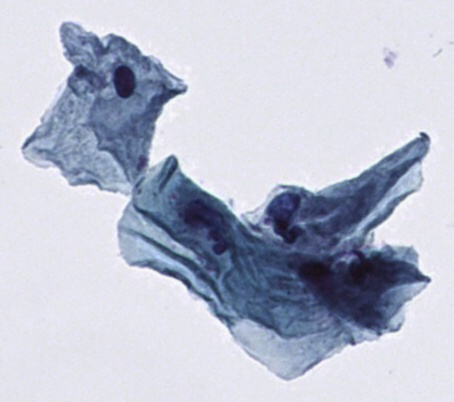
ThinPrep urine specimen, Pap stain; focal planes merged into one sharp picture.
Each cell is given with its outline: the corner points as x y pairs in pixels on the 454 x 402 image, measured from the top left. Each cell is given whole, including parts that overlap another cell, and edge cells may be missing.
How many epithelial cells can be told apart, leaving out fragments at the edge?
In this view: 4 superficial squamous cells.
Superficial squamous epithelial cell at [67 21 61 27 61 40 65 56 75 65 73 73 69 76 64 93 45 111 40 125 21 147 21 153 33 165 57 167 75 187 91 185 103 191 131 195 147 175 157 119 173 97 179 97 186 92 187 84 169 74 155 57 143 54 127 39 114 33 97 37 77 23]
Superficial squamous epithelial cell at [428 134 419 135 410 145 363 170 344 185 331 190 306 191 285 186 257 202 244 216 242 224 258 233 274 250 304 259 336 259 366 249 369 235 421 186 423 163 432 149]
Superficial squamous epithelial cell at [138 182 117 224 117 243 121 257 133 267 151 269 184 282 189 293 204 302 212 314 227 325 239 345 276 376 287 381 296 379 325 357 335 355 348 345 367 338 357 328 338 318 326 302 317 275 316 257 295 253 267 233 252 228 237 218 223 201 202 190 187 177 177 156 171 155 160 160]
Superficial squamous epithelial cell at [284 254 283 260 311 294 335 317 353 325 364 339 375 339 384 333 401 329 405 303 421 293 429 283 429 277 419 270 417 253 413 248 373 247 364 237 347 241 332 255 288 252]